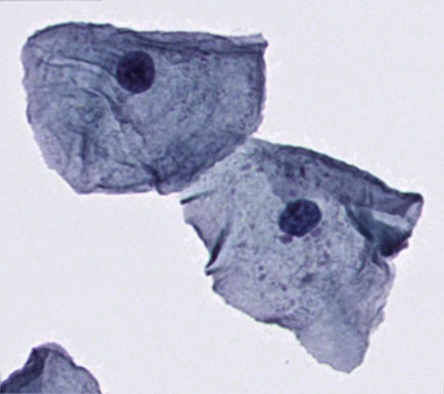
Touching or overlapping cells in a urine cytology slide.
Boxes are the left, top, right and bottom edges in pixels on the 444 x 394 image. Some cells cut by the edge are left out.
Superficial squamous cells: left=20, top=21, right=266, bottom=194; left=156, top=129, right=424, bottom=373
2 superficial squamous cells.